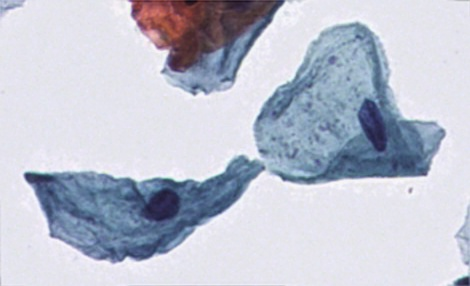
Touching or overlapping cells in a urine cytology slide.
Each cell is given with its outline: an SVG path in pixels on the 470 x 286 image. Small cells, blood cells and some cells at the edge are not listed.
1. Superficial squamous cell: d="M253 126L257 151L271 173L282 180L300 185H316L339 179L425 176L431 169L433 158L445 135L444 129L433 121H411L401 117L389 85L387 55L374 33L361 23L334 25L319 35L310 44L305 61L294 79L273 93Z"
2. Superficial squamous cell: d="M263 165L258 159L239 155L232 158L226 172L207 181H136L128 178L115 179L102 173H29L25 179L37 194L52 237L73 245L93 259L121 263L127 259L144 261L176 248L199 225L229 209L259 175Z"
Cells identified: 2 superficial squamous cells.